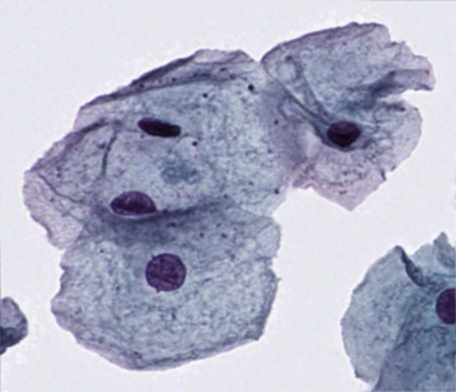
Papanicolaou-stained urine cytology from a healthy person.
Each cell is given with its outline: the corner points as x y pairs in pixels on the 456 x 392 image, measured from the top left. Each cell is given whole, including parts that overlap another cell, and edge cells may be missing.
- [377 22 351 22 345 26 326 28 274 46 260 62 264 80 258 96 258 116 268 148 281 162 288 184 293 188 312 188 325 199 336 202 347 210 354 210 368 194 382 186 387 174 409 157 422 136 422 115 416 107 404 101 402 95 408 90 434 88 434 72 430 62 392 39 388 28]: superficial squamous cell
- [309 114 286 86 266 74 242 50 200 50 190 57 150 70 124 88 84 104 74 119 72 132 51 145 24 174 22 199 30 216 45 229 51 244 60 249 69 250 84 240 106 240 124 246 162 246 182 232 199 232 212 236 219 250 226 250 286 200 292 179 302 166 312 140]: superficial squamous cell
- [282 231 272 218 258 216 226 200 208 200 184 210 168 210 141 216 128 216 109 208 96 208 88 218 83 237 62 255 60 291 51 300 50 308 59 325 68 330 84 348 120 368 171 370 194 360 209 358 236 346 254 342 262 336 278 292 278 276 272 262 280 246]: superficial squamous cell
Cells identified: 3 superficial squamous cells.